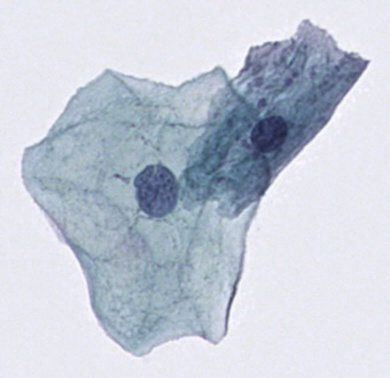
Touching or overlapping cells in a urine cytology slide.
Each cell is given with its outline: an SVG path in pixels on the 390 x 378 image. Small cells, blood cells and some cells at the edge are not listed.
Superficial squamous epithelial cell at d="M370 61L357 53L340 50L328 33L311 25L307 19L300 23L288 40L251 47L245 66L211 98L207 127L192 145L187 169L179 179L177 196L182 201L183 209L191 211L207 204H218V211L224 217L243 216L265 195L302 149L329 125L347 94L360 83Z"
Superficial squamous epithelial cell at d="M222 67L199 75L181 87H170L107 70L96 80L81 87L72 96L62 116L55 121L49 135L26 148L23 153L21 177L26 189L51 221L57 237L77 255L86 275L91 307L103 331L115 343L138 357L147 355L157 345L179 337H202L211 343H219L224 339L229 330L231 305L243 274L245 235L256 213L259 198L275 178V173L262 156L258 144L257 108L229 79L228 72Z"
2 superficial squamous cells.